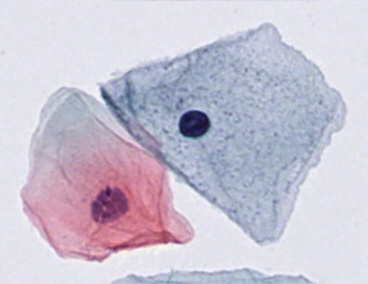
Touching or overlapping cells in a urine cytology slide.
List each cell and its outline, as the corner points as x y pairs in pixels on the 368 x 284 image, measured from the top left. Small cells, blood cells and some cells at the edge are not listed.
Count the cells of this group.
In this view: 2 superficial squamous cells.
1. Superficial squamous epithelial cell: [101 86 100 96 134 142 157 157 180 181 222 210 254 242 265 246 276 242 282 236 304 179 320 161 332 134 343 127 346 120 346 108 341 95 326 84 316 64 296 48 281 41 280 33 271 24 240 34 230 34 174 58 146 62]
2. Superficial squamous epithelial cell: [53 93 40 112 40 123 30 142 30 169 20 198 24 214 57 254 69 260 102 262 117 252 167 244 186 244 193 239 194 228 174 209 168 168 160 156 123 135 121 132 123 124 118 116 94 96 77 88 61 88]